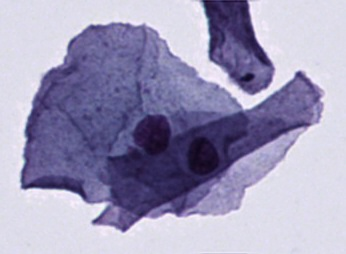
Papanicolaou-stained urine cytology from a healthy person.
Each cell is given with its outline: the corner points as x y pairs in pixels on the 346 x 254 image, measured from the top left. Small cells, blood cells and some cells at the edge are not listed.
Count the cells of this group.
In this view: 2 superficial squamous cells.
- [83 29 71 41 63 62 46 73 36 92 25 131 26 144 20 175 22 190 67 190 89 205 111 203 147 219 153 219 166 211 187 214 232 165 228 147 248 137 249 120 236 97 220 85 200 77 194 68 176 57 170 51 166 40 149 25 111 24]: superficial squamous epithelial cell
- [324 93 308 77 297 71 284 86 249 109 194 131 112 157 111 203 102 215 93 220 92 225 123 232 146 213 220 217 240 211 247 189 269 176 290 153 303 132 320 122]: superficial squamous epithelial cell